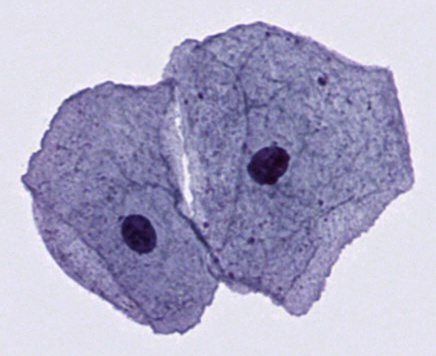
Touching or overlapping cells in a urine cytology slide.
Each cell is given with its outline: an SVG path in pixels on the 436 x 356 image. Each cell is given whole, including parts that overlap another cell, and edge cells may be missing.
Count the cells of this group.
Cells identified: 2 superficial squamous cells.
- d="M180 42L168 60L164 79L172 88L175 107L180 116L182 142L190 170V188L194 200L192 221L206 250V266L232 291L238 294H264L292 316H304L325 290L328 274L342 248L364 234L398 194L410 190L413 186L414 169L408 135L392 72L383 66L359 64L309 37L286 32L266 22L238 24L204 40L190 38Z": superficial squamous cell
- d="M80 90L58 109L42 136L40 150L31 156L22 176V185L32 196V215L36 228L53 259L70 278L131 320L147 325L160 334H183L198 324L201 314L214 300L218 290V273L209 246L184 198V142L176 125V85L166 78L152 86L102 82L94 88Z": superficial squamous cell